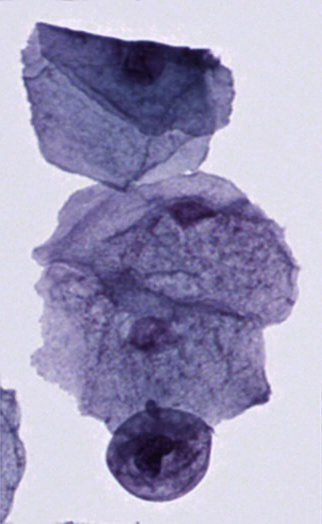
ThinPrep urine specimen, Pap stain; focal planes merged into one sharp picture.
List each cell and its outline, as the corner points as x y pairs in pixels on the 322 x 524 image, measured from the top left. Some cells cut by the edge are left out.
1. Superficial squamous epithelial cell: [33 28 31 38 21 52 21 78 31 104 31 124 36 132 40 152 47 162 59 169 89 176 114 188 156 184 197 170 209 152 210 138 230 120 235 98 233 74 205 48 183 48 147 40 128 42 49 24 37 24]
2. Superficial squamous epithelial cell: [299 296 299 264 288 247 285 233 279 224 246 199 234 183 203 172 128 188 98 185 79 190 60 210 57 228 41 248 42 264 63 262 84 270 106 295 119 306 132 312 139 312 159 300 176 308 216 312 253 328 266 328 288 319]
3. Superficial squamous epithelial cell: [43 268 36 285 43 303 43 343 32 353 31 367 38 370 42 380 54 383 70 395 79 416 97 420 111 433 128 440 155 438 184 442 209 425 224 420 241 409 258 407 271 400 273 394 266 382 262 352 263 334 252 317 224 312 185 299 168 299 158 290 146 289 117 276 86 272 70 260 48 262]
4. Superficial squamous epithelial cell: [151 404 118 427 109 442 105 459 110 472 127 492 151 502 170 502 183 497 203 480 211 458 213 433 209 424 187 410]
Cells identified: 4 superficial squamous cells.